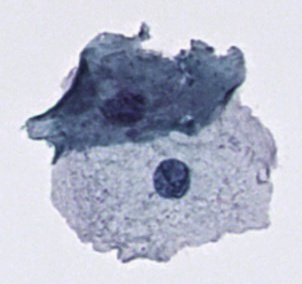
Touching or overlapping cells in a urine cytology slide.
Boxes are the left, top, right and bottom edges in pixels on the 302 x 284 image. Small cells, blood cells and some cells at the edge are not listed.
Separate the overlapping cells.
2 superficial squamous cells.
- left=27, top=22, right=246, bottom=167: superficial squamous epithelial cell
- left=51, top=49, right=278, bottom=264: superficial squamous epithelial cell